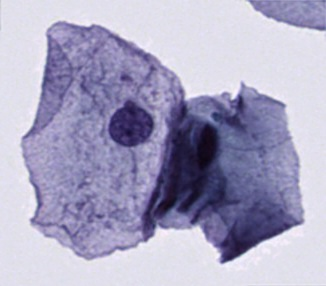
Urine cytology, liquid-based preparation, Papanicolaou stain.
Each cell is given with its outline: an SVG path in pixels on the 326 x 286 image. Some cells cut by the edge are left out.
1. Superficial squamous epithelial cell: d="M57 21L47 30V61L35 121L21 140L23 160L37 195V207L31 225L81 258L100 259L116 251L131 249L151 239L166 215L179 202L188 198L203 199L207 182L195 139V121L189 112L185 90L178 76L153 56L100 25L80 27L67 21Z"
2. Superficial squamous epithelial cell: d="M252 87H241L235 95L195 97L177 107L169 122L165 167L159 193L153 205L155 223L161 227L185 229L199 226L209 243L218 250L219 258L224 263L263 241L298 226L305 217L299 187L301 163L289 131L285 106Z"
2 superficial squamous cells.